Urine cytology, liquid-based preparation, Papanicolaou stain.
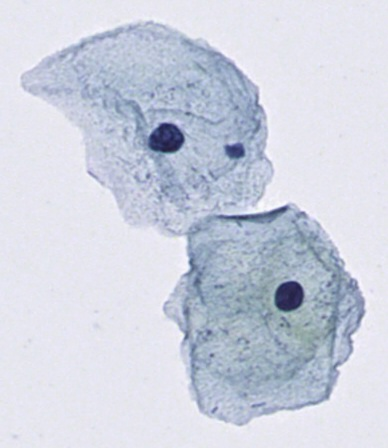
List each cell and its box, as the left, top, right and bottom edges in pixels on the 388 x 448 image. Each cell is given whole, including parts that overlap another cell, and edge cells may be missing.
Superficial squamous cells: left=20, top=22, right=274, bottom=238; left=164, top=204, right=364, bottom=426
2 superficial squamous cells.